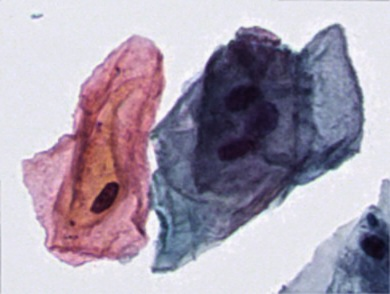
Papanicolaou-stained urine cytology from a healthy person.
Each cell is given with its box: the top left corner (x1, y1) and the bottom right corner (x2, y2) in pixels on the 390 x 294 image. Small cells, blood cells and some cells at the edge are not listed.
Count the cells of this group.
3 superficial squamous cells.
Superficial squamous epithelial cell at x1=196, y1=25, x2=317, y2=194
Superficial squamous epithelial cell at x1=149, y1=25, x2=363, y2=273
Superficial squamous epithelial cell at x1=21, y1=35, x2=167, y2=265